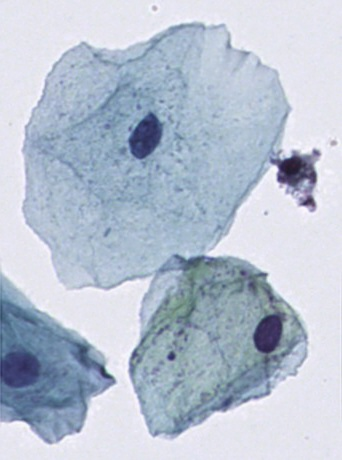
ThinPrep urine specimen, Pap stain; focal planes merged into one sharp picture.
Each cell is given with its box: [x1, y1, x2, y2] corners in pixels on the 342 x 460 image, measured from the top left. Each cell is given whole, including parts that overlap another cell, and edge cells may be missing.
- [23, 22, 289, 290]: superficial squamous epithelial cell
- [129, 256, 309, 440]: superficial squamous epithelial cell
Cells identified: 2 superficial squamous cells.